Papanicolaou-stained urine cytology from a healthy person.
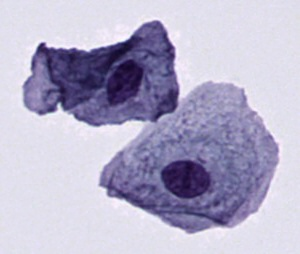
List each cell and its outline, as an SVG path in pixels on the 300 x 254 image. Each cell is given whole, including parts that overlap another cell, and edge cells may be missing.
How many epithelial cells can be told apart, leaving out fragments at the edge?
Cells identified: 2 superficial squamous cells.
1. Superficial squamous cell: d="M166 27L158 21L144 23L127 41L92 51L39 46L32 55V77L24 83L25 106L38 115L51 113L60 107L75 119L92 125L160 119L175 109L180 98L174 67L176 51L170 43Z"
2. Superficial squamous cell: d="M233 83L209 81L198 85L181 100L176 109L146 125L139 136L111 158L104 167L98 181L102 189L110 196L134 204L188 233H200L210 227H236L256 213L270 187L280 150L274 137L265 129L260 115L248 107L244 91Z"